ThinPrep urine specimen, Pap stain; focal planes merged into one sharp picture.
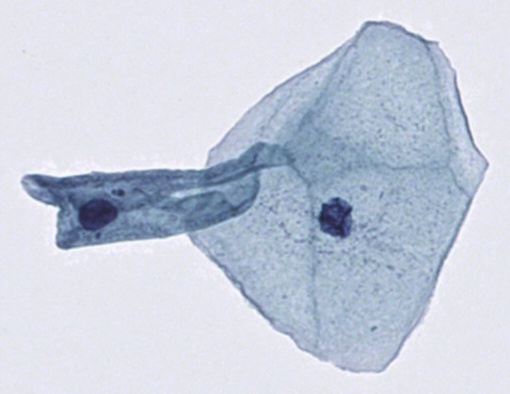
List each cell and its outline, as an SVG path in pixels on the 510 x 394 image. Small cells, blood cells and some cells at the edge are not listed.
- d="M389 21L363 23L356 34L339 49L272 90L249 109L210 152L209 165L203 172L205 187L185 201V227L191 241L223 269L239 293L278 331L291 337L300 349L353 373L385 371L399 355L412 330L425 317L441 267L457 239L475 191L489 166L487 157L476 147L471 137L457 87V75L441 47L430 39Z": superficial squamous epithelial cell
- d="M259 167L251 161L241 160L220 163L203 171L153 169L90 171L77 177L27 175L22 179L21 186L23 191L35 200L59 209L56 245L61 249H80L121 241L161 239L207 229L245 213L255 202L259 192Z": superficial squamous epithelial cell
Cells identified: 2 superficial squamous cells.